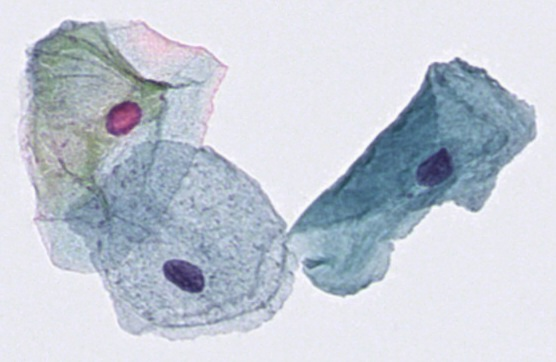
Urine cytology, liquid-based preparation, Papanicolaou stain.
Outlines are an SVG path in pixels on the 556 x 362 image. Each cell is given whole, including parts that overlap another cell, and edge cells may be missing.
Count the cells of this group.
Cells identified: 3 superficial squamous cells.
Superficial squamous cell at d="M143 21H66L36 41L28 51L24 72L28 99L25 114L20 121V153L36 191V227L44 239L53 264L66 271L104 273L122 262L132 247L159 226L180 190L195 155L206 140L208 121L214 112L215 91L226 75L225 65L204 47L184 45L166 39Z"
Superficial squamous cell at d="M529 104L508 93L488 72L480 67H473L462 59L432 64L407 108L292 225L288 241L300 259L304 274L326 293L342 296L356 294L384 275L394 243L412 231L434 205L452 201L470 211L482 208L495 187L500 169L511 162L536 136V115Z"
Superficial squamous cell at d="M75 202L66 216L67 223L86 241L92 267L101 274L112 297L116 319L128 334L153 333L174 341H187L204 335L245 333L274 317L292 291L299 261L288 239V227L284 217L277 212L254 177L213 148L205 145L192 147L170 139L140 145L99 186Z"